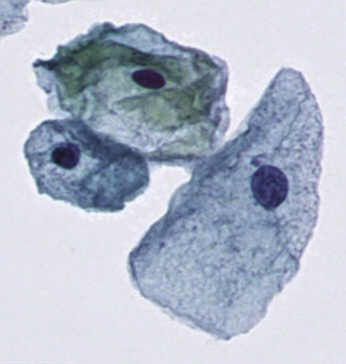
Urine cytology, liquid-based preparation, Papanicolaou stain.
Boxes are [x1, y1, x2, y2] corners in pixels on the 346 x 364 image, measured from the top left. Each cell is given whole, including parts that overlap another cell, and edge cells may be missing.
1. Superficial squamous epithelial cell: [33, 22, 233, 174]
2. Superficial squamous epithelial cell: [23, 119, 151, 212]
3. Superficial squamous epithelial cell: [127, 68, 323, 340]
3 superficial squamous cells.